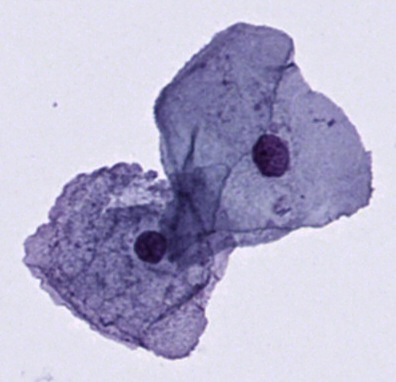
ThinPrep urine specimen, Pap stain; focal planes merged into one sharp picture.
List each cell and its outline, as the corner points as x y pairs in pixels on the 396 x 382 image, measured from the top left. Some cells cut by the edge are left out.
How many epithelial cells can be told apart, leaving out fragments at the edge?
Cells identified: 2 superficial squamous cells.
Superficial squamous epithelial cell at [286 34 246 23 228 25 206 41 157 97 153 119 159 130 160 155 173 189 173 199 160 221 159 229 163 234 166 250 180 269 199 267 221 252 262 247 305 228 318 229 336 219 354 218 372 200 372 152 365 151 355 126 339 104 308 86 296 67 294 46]
Superficial squamous epithelial cell at [76 176 63 188 47 222 24 241 26 269 35 276 46 294 98 334 133 349 147 349 158 357 174 361 188 357 204 333 208 323 208 300 218 281 224 277 230 253 236 245 236 238 220 205 224 173 219 169 190 167 170 177 168 181 140 165 121 163]